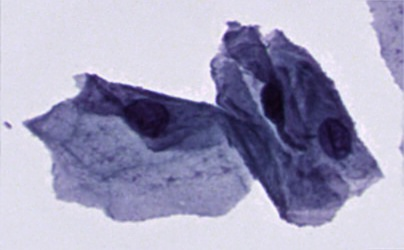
Touching or overlapping cells in a urine cytology slide.
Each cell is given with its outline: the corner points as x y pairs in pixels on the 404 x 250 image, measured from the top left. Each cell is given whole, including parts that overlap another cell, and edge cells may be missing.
Superficial squamous cell at [229 25 221 39 219 53 210 61 210 72 216 84 218 109 226 119 228 139 248 169 265 187 285 221 296 225 324 225 348 198 364 193 370 185 378 183 382 178 382 171 359 139 352 118 334 83 325 76 309 52 294 44 282 32 270 31 264 35 256 25]
Superficial squamous cell at [23 122 29 134 41 141 51 152 54 196 61 202 102 210 113 222 132 224 147 218 174 214 222 216 248 195 270 159 266 134 260 127 250 125 204 102 193 102 172 94 160 95 143 88 130 88 124 83 113 84 88 73 75 76 79 91 72 98]
2 superficial squamous cells.